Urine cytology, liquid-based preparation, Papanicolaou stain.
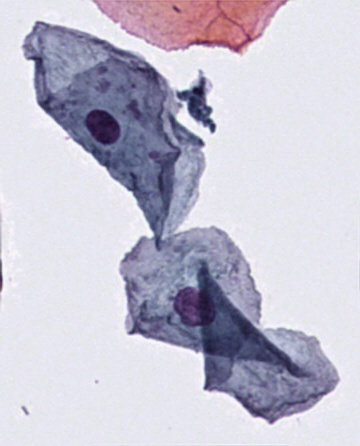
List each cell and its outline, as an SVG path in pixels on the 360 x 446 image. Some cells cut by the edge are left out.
1. Superficial squamous epithelial cell: d="M36 24L24 42V49L36 65L34 91L38 105L134 195L156 239H170L196 205L198 186L206 160L201 138L178 119L180 103L168 81L136 53L118 49L82 31L50 23Z"
2. Superficial squamous epithelial cell: d="M140 235L127 251L121 266L127 302L126 324L130 330L139 336L165 340L200 355L212 358L236 357L258 332L262 311L247 260L235 245L232 235L225 229L215 227L192 229L171 236Z"
3. Superficial squamous epithelial cell: d="M200 258L199 294L205 320L202 358L204 388L210 391L231 392L251 416L262 422L306 413L332 393L340 383L341 373L328 350L313 337L302 332L284 328H260L254 325L227 296L212 268L204 258Z"
3 superficial squamous cells.